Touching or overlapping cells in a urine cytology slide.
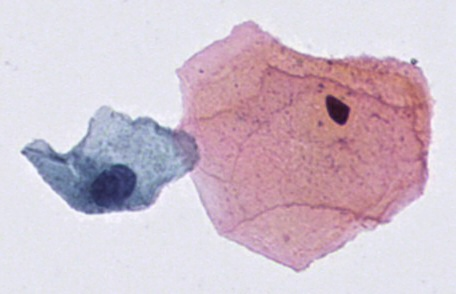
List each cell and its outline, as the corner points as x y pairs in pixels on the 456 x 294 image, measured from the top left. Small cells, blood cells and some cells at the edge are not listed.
- [244 21 222 40 214 41 191 56 177 70 182 91 182 120 174 129 174 139 178 151 192 171 198 196 214 229 224 239 246 247 249 251 290 269 304 271 312 262 342 247 360 231 370 231 390 222 420 197 428 181 428 149 432 143 434 99 428 81 416 63 396 57 370 55 343 59 304 55 264 31 258 23]: superficial squamous epithelial cell
- [22 148 24 157 65 202 76 210 90 215 146 210 158 201 165 186 190 173 198 157 196 141 184 129 164 127 150 117 132 119 106 105 94 113 85 138 68 153 57 153 42 141 34 141]: superficial squamous epithelial cell
2 superficial squamous cells.